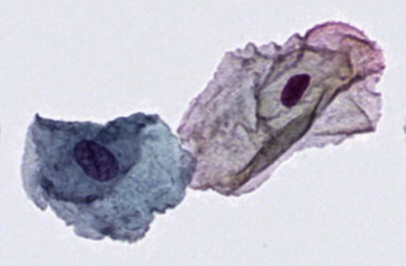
ThinPrep urine specimen, Pap stain; focal planes merged into one sharp picture.
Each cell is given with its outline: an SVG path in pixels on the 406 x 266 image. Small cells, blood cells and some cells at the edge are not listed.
1. Superficial squamous cell: d="M373 39L349 23L325 21L301 35L291 36L281 45L249 43L239 51L229 52L221 59L211 82L192 101L177 129L179 143L183 148V175L188 188L195 191H217L222 195L238 197L260 188L281 161L301 148L337 145L355 135L373 132L379 124L383 108L379 85L385 69V57Z"
2. Superficial squamous cell: d="M197 159L175 137L164 119L153 113H137L113 119L105 125L55 121L40 115L32 121L25 137L21 181L23 189L35 205L57 214L72 226L79 237L135 243L145 237L157 215L171 210L183 201L197 169Z"
In this view: 2 superficial squamous cells.